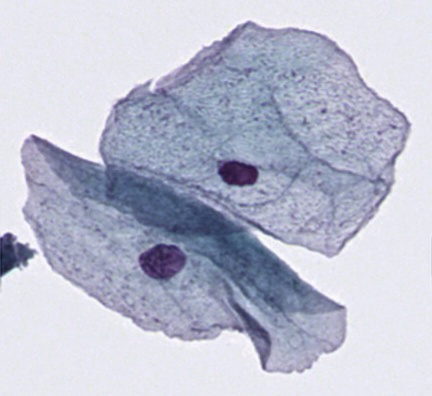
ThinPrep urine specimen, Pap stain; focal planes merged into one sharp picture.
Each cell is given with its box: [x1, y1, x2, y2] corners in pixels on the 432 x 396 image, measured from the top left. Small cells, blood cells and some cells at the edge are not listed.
Superficial squamous cell at [98, 22, 410, 256]
Superficial squamous cell at [22, 136, 346, 372]
2 superficial squamous cells.